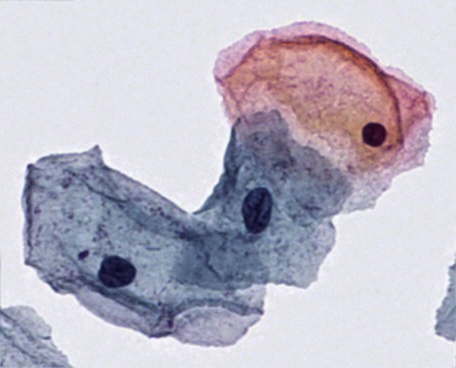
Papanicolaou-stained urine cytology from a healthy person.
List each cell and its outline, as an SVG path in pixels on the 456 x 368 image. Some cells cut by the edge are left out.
1. Superficial squamous epithelial cell: d="M221 51L214 64V82L222 98L224 116L232 122L233 136L250 150L260 179L291 211L315 220H328L343 211L369 210L388 190L396 175L414 170L423 164L430 147V130L436 101L400 68L378 64L367 47L348 33L321 22H295L274 30L252 31Z"
2. Superficial squamous epithelial cell: d="M276 110H256L241 116L233 123L224 156L222 176L212 196L190 220L188 234L176 265V272L184 282L227 290L266 282L307 288L318 276V269L336 239V229L330 218L346 209L352 187L340 168L290 132L289 124Z"
3. Superficial squamous epithelial cell: d="M29 165L22 195L24 262L53 291L74 295L86 310L114 326L136 330L152 338H174L182 344L226 348L237 343L261 318L264 312V285L270 275L261 252L248 236L203 224L196 216H190L174 202L166 200L162 194L107 167L98 148L81 154H50Z"
3 superficial squamous cells.